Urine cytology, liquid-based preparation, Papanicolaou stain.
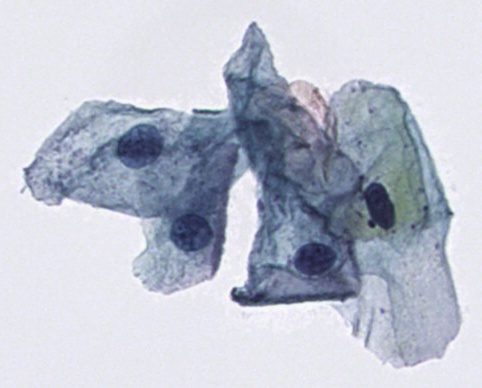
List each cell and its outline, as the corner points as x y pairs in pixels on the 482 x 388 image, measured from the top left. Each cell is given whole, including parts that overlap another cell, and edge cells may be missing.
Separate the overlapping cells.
Cells identified: 5 superficial squamous cells.
- [253 20 224 67 222 88 237 126 239 142 265 203 281 216 310 224 334 220 361 210 374 196 370 178 346 144 326 126 313 105 299 92 288 71 276 61 268 30]: superficial squamous cell
- [23 176 34 197 48 206 57 206 69 198 75 202 133 214 139 218 165 216 218 187 229 164 225 141 229 132 232 132 245 158 245 169 252 164 255 139 250 127 231 110 197 110 185 114 169 108 149 110 131 104 94 100 77 108 45 140]: superficial squamous cell
- [352 80 342 85 331 96 329 109 309 146 311 165 293 178 283 193 289 210 289 226 293 237 293 248 285 269 292 276 309 283 331 283 337 286 342 298 340 309 349 321 353 336 385 363 395 368 408 368 441 357 461 327 461 310 447 258 447 237 453 210 447 202 444 187 438 178 433 156 424 142 421 128 403 97 393 86 375 84 369 80]: superficial squamous cell
- [223 165 207 158 199 158 174 193 153 194 147 200 142 213 147 245 133 260 131 269 152 292 174 294 207 282 218 272 225 250 227 199 233 182 229 171]: superficial squamous cell
- [359 197 341 196 323 206 311 206 296 198 283 206 277 206 268 200 258 201 259 228 247 259 247 279 243 286 232 292 234 301 244 306 337 302 339 311 349 320 352 331 360 340 355 319 359 294 363 289 363 268 357 254 357 243 367 217]: superficial squamous cell